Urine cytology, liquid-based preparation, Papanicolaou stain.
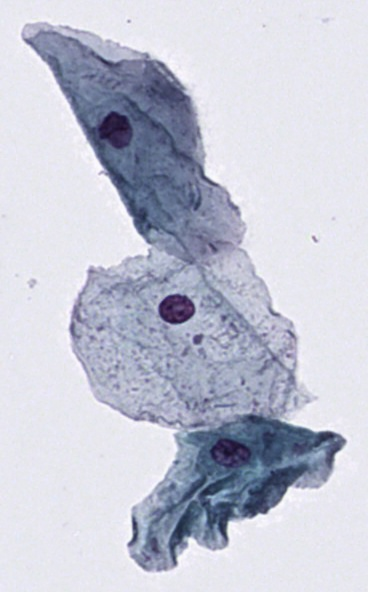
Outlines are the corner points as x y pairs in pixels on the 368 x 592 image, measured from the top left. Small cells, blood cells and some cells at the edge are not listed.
1. Superficial squamous epithelial cell: [26 24 22 29 22 40 55 74 80 128 116 186 144 240 155 250 178 260 202 266 239 247 244 240 246 226 226 189 204 174 206 153 198 126 196 106 179 79 167 66 137 50 108 42 86 30 50 26 45 22]
2. Superficial squamous epithelial cell: [91 267 73 306 70 342 88 376 92 394 124 416 154 422 166 428 178 428 183 432 221 434 241 443 254 453 272 431 273 425 285 424 312 400 311 392 302 386 296 376 298 342 294 326 286 316 273 308 266 284 237 242 198 226 182 232 158 230 150 237 152 249 148 253 132 256 110 268]
3. Superficial squamous epithelial cell: [346 440 335 432 314 432 253 415 234 418 212 430 178 431 178 454 168 474 148 498 132 508 134 532 128 551 143 569 164 572 175 568 180 554 192 540 211 550 224 549 228 544 226 527 230 522 268 514 277 507 290 486 322 486 332 475 334 458 346 446]
Cells identified: 3 superficial squamous cells.